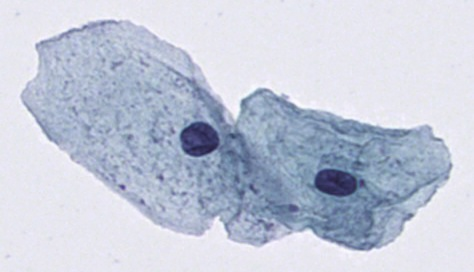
ThinPrep urine specimen, Pap stain; focal planes merged into one sharp picture.
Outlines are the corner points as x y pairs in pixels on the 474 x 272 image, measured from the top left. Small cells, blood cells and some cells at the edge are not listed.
- [38 44 39 72 23 90 22 102 50 141 64 149 72 160 87 168 109 190 131 203 152 222 181 234 201 236 208 231 215 219 230 222 261 197 267 180 267 168 261 154 252 147 220 97 211 90 204 73 185 50 159 40 150 31 133 22 119 20 91 22]: superficial squamous cell
- [221 220 231 240 241 244 261 246 279 240 289 233 309 230 325 241 350 250 376 250 395 241 403 232 405 224 447 182 451 175 450 154 445 143 427 126 369 126 320 110 304 110 289 99 267 88 261 88 243 100 237 124 223 148 225 204]: superficial squamous cell
Cells identified: 2 superficial squamous cells.